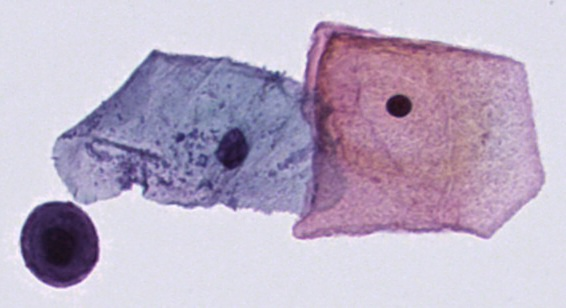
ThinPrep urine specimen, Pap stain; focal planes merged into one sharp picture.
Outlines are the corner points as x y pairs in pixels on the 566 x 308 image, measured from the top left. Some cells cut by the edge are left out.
Superficial squamous cell at [316 25 309 40 303 94 299 104 301 114 313 130 311 175 305 204 293 226 294 237 299 240 355 238 377 232 461 232 478 238 489 238 541 190 545 184 545 172 539 156 527 70 520 61 435 40 385 36 367 28 357 28 341 22 323 22]
Superficial squamous cell at [53 146 53 166 80 204 115 198 134 186 145 198 159 204 176 204 185 208 227 204 236 210 250 208 263 214 287 212 310 216 334 207 349 186 343 150 333 128 333 110 325 98 286 74 271 72 223 56 180 56 159 50 152 51 111 98 63 132]
Superficial squamous cell at [44 202 30 211 21 228 21 256 28 268 41 281 57 288 74 286 88 277 98 262 101 253 99 234 91 218 75 204 58 200]
Cells identified: 3 superficial squamous cells.